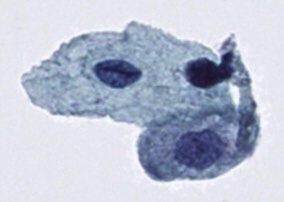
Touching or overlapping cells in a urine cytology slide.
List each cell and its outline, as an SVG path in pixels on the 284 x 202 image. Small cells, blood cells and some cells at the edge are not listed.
Superficial squamous epithelial cell at d="M231 35L220 47L221 73L237 89L248 88L253 84V79L243 60L237 38Z"
Superficial squamous epithelial cell at d="M230 72L222 60L202 44L180 40L156 27L133 21L120 33L99 31L78 35L58 48L53 56L26 72L20 82L30 100L49 113L87 119L107 117L149 127L178 113H206L215 110L216 98L230 83Z"
Superficial squamous epithelial cell at d="M255 107L237 109L230 97L229 89L224 87L218 90L212 101L204 107H178L154 119L140 133L136 145L138 160L148 175L161 183H172L178 179H214L224 175L257 149L260 140V120Z"
In this view: 3 superficial squamous cells.